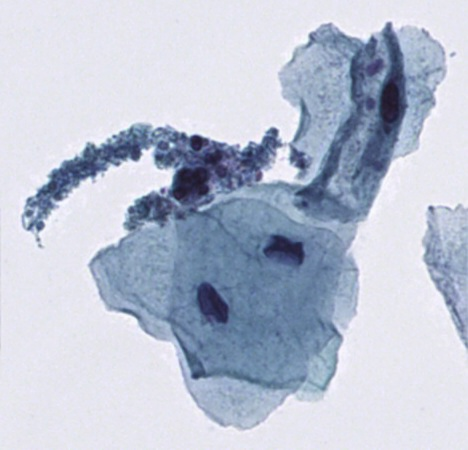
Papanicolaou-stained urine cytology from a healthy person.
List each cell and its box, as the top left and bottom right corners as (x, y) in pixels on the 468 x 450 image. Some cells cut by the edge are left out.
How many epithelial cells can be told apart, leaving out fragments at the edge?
3 superficial squamous cells.
Superficial squamous cells: (280, 23), (446, 225); (166, 182), (357, 404); (91, 196), (360, 429)